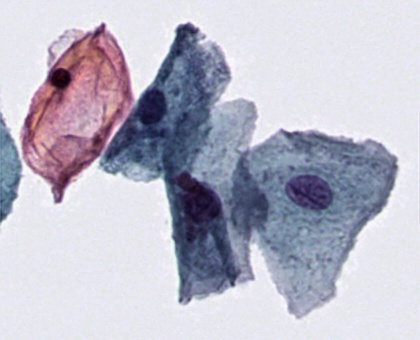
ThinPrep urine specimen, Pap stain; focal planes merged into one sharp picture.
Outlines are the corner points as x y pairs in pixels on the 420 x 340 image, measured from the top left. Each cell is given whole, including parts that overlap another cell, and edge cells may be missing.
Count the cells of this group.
In this view: 4 superficial squamous cells.
- [103 24 90 32 72 28 51 43 48 48 50 67 47 76 32 98 21 131 22 161 49 184 56 202 62 202 69 185 106 150 108 141 132 116 136 105 123 50 112 32]: superficial squamous cell
- [191 23 177 27 174 44 164 64 134 104 130 116 99 156 98 165 107 174 118 174 134 182 153 182 188 167 202 146 212 110 228 87 232 74 220 46 207 41]: superficial squamous cell
- [250 100 241 98 218 102 189 112 182 118 166 143 164 182 174 226 174 245 180 280 178 300 183 305 225 292 230 286 246 284 254 275 250 264 250 238 266 214 266 198 250 160 250 147 258 111]: superficial squamous cell
- [375 140 355 142 347 137 330 136 318 130 279 130 250 148 238 162 226 204 228 228 235 238 244 242 253 240 256 242 274 285 285 297 288 310 295 318 306 316 335 298 336 283 342 266 352 252 361 230 382 212 388 202 398 172 398 161]: superficial squamous cell